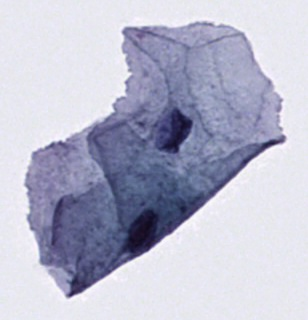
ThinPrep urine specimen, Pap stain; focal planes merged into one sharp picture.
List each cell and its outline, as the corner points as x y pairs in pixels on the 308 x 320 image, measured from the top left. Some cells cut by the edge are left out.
1. Superficial squamous epithelial cell: [235 28 210 22 194 22 181 28 124 28 122 52 130 72 126 83 126 95 114 102 111 116 86 130 86 140 90 156 108 182 118 214 126 225 136 226 152 222 164 228 176 228 203 207 254 156 282 144 285 140 280 128 282 100 273 83 254 59 248 38]
2. Superficial squamous epithelial cell: [125 112 114 112 84 132 36 150 30 158 28 172 24 177 28 193 28 225 40 246 40 262 63 293 69 297 88 289 115 271 120 264 154 248 199 208 187 194 176 170 148 144 140 127]
Cells identified: 2 superficial squamous cells.